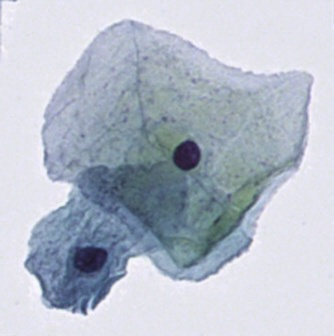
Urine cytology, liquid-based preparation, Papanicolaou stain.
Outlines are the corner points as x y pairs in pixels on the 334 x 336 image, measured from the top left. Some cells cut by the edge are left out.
- [123 20 103 30 91 42 45 111 45 123 41 133 45 170 53 180 73 182 93 202 127 214 144 233 143 251 160 273 171 280 202 282 250 248 257 222 267 202 301 166 309 135 309 98 313 77 309 72 253 74 231 68 213 60 201 48 173 33 157 30 134 20]: superficial squamous epithelial cell
- [180 171 165 164 119 168 89 166 83 170 65 204 36 223 29 239 29 254 25 267 41 282 44 304 49 308 70 310 80 316 89 314 105 300 113 285 125 276 131 259 150 254 176 237 185 224 187 207 185 178]: superficial squamous epithelial cell
2 superficial squamous cells.